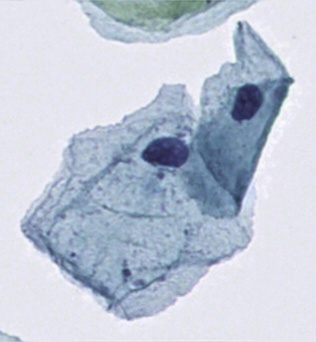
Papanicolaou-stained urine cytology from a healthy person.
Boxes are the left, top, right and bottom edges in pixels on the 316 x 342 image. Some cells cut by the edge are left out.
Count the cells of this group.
2 superficial squamous cells.
- left=180, top=21, right=294, bottom=219: superficial squamous epithelial cell
- left=20, top=83, right=254, bottom=320: superficial squamous epithelial cell